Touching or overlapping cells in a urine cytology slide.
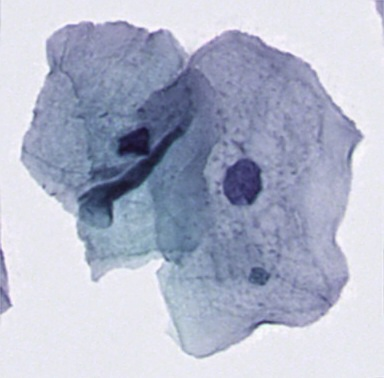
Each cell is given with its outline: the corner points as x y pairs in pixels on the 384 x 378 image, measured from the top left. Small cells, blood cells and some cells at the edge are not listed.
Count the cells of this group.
Cells identified: 2 superficial squamous cells.
- [161 26 111 20 58 30 47 48 41 92 20 152 20 166 30 183 49 201 81 223 85 257 91 276 95 279 121 276 151 268 161 261 191 255 206 245 213 229 215 207 211 198 209 168 224 141 227 107 207 81 189 44 176 33]: superficial squamous epithelial cell
- [237 31 225 32 185 64 161 89 151 94 136 113 139 142 158 181 157 203 162 260 157 287 180 334 185 351 193 360 202 360 224 350 255 329 310 325 328 311 334 301 335 304 340 302 350 282 349 264 337 244 337 234 350 192 354 150 362 134 353 120 344 113 336 88 303 55]: superficial squamous epithelial cell